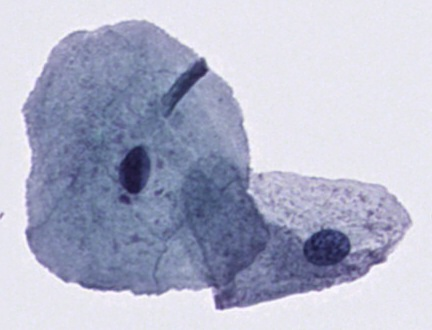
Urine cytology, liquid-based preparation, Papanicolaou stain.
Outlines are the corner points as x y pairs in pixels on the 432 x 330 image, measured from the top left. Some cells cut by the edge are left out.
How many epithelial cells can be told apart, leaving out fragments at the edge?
2 superficial squamous cells.
1. Superficial squamous cell: [69 35 52 49 42 75 22 110 32 149 32 167 26 183 26 241 31 251 43 266 62 281 96 291 161 295 170 289 199 291 226 284 254 260 264 247 268 236 268 225 254 199 248 195 250 147 244 129 242 109 235 100 231 87 186 45 146 21 132 19 106 25 94 31 77 31]
2. Superficial squamous cell: [182 194 184 218 198 243 202 266 209 283 214 287 214 306 219 311 322 291 362 278 389 257 412 225 401 202 382 185 352 179 304 177 283 171 251 173 246 169 222 163 204 163 191 172]